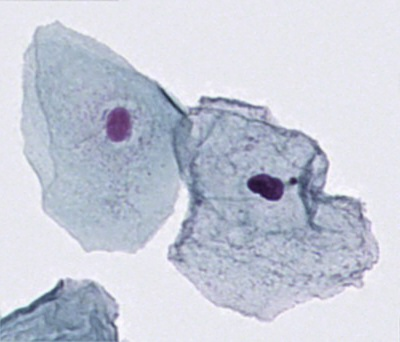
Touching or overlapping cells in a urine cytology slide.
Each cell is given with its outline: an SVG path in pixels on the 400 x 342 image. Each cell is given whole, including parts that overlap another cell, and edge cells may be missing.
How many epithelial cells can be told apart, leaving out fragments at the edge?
In this view: 2 superficial squamous cells.
- d="M42 26L37 29L32 44L24 55L20 121L24 137V154L42 184V207L47 215L74 236L86 251L136 253L152 239L174 211L180 191L182 167L192 153L190 114L164 87L138 72L126 59L104 44L78 34L62 23Z": superficial squamous epithelial cell
- d="M202 97L196 107L187 112L174 142V155L180 179L188 189L190 200L188 213L182 221L178 237L168 251V258L173 266L206 299L218 307L233 309L260 321H272L282 311L310 299H328L348 287H360L365 273L378 261V245L372 226L364 215V207L357 199L344 195H328L324 192L328 157L321 146L306 134L279 125L271 111L260 105H249L244 101L224 97Z": superficial squamous epithelial cell